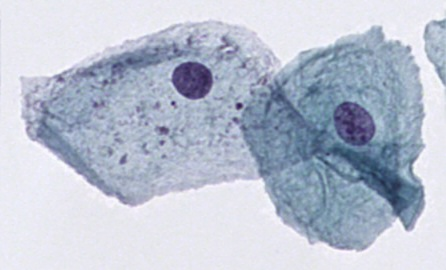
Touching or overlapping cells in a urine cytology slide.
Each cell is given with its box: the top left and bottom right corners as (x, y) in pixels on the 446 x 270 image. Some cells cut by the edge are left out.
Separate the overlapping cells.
Cells identified: 2 superficial squamous cells.
- (21, 21), (319, 205): superficial squamous epithelial cell
- (241, 27), (425, 251): superficial squamous epithelial cell